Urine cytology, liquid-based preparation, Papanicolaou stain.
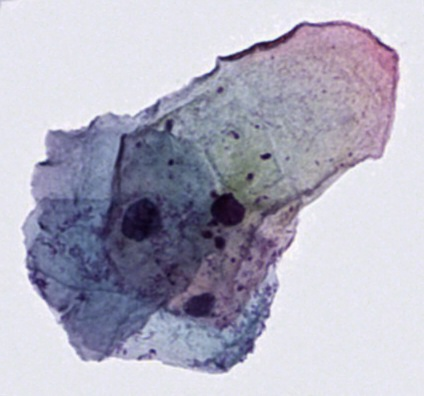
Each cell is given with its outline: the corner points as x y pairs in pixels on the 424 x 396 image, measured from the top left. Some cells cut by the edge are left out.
- [367 30 341 22 317 21 299 25 276 40 234 52 214 63 200 78 145 111 140 119 140 126 148 131 159 150 243 220 266 226 277 225 306 207 352 167 362 161 384 161 387 158 399 66 395 52]: superficial squamous cell
- [124 112 109 114 84 128 64 131 43 129 44 159 34 170 34 200 24 233 24 244 34 282 61 322 79 359 91 365 115 363 117 360 112 359 214 264 226 238 230 206 227 193 205 165 196 137 187 130 158 125]: superficial squamous cell
- [244 75 202 95 163 119 126 135 121 143 120 172 111 192 108 246 119 276 126 278 145 296 176 315 207 328 218 328 229 323 246 304 250 294 269 280 284 254 289 238 291 242 298 222 296 198 282 154 268 129 262 107]: superficial squamous cell
- [171 203 155 212 138 227 104 292 95 303 92 311 94 345 102 352 123 360 170 365 193 375 235 372 239 363 266 332 278 305 282 275 275 251 262 230 250 218 226 203 202 199 184 199]: superficial squamous cell
Cells identified: 4 superficial squamous cells.